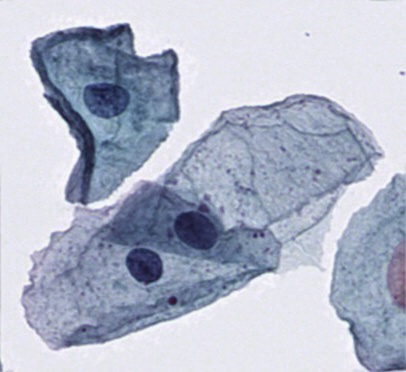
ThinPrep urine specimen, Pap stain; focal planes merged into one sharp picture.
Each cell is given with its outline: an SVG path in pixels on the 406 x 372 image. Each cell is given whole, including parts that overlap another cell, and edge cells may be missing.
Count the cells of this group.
Cells identified: 3 superficial squamous cells.
Superficial squamous epithelial cell at d="M127 24H115L109 28L80 26L40 36L29 48L31 62L40 76L46 100L63 116L81 152L65 187V200L71 204L93 202L114 193L129 174L147 162L156 148L166 140L181 116L179 58L176 52L167 50L155 56H138L133 52V32Z"
Superficial squamous epithelial cell at d="M384 153L371 132L358 119L333 100L323 96L293 94L269 106L233 108L221 114L206 133L189 144L181 158L163 174L157 185V213L148 218H131L123 213L120 206L115 234L127 246H143L164 254H180L190 258L247 262L267 272H289L298 266L318 264L323 260V244L329 232L332 211L344 187L372 175L376 164L383 160Z"
Superficial squamous epithelial cell at d="M275 236L263 228L246 224L227 226L209 204L189 199L171 188L143 180L114 210L78 206L69 228L55 233L47 247L36 251L31 260L29 283L21 294L27 324L44 339L49 348L54 350L115 340L153 324L200 310L247 286L259 274L282 272L283 254Z"